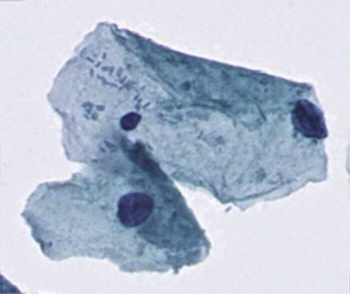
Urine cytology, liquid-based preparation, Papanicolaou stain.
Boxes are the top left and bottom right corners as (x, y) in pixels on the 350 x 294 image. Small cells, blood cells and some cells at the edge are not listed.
Superficial squamous cells: (47, 23), (329, 209); (23, 141), (211, 273)
In this view: 2 superficial squamous cells.